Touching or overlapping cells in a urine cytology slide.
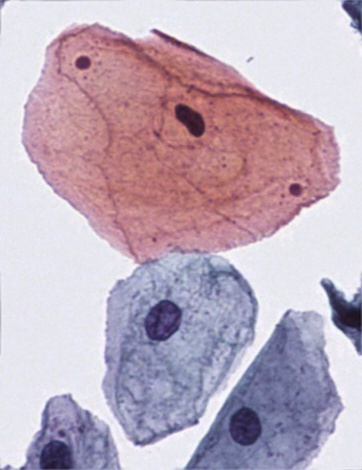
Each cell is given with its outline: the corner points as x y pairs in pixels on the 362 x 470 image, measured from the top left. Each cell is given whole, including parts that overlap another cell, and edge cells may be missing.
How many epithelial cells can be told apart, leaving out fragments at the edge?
In this view: 3 superficial squamous cells.
Superficial squamous cell at [25 103 23 147 42 177 60 198 65 199 88 220 94 232 115 250 138 263 154 263 173 253 219 253 266 239 293 221 305 208 325 199 341 181 341 153 332 126 305 111 287 107 267 97 233 67 221 63 194 45 157 29 150 30 137 41 101 23 74 23 64 28 47 45 43 71]
Superficial squamous cell at [221 256 171 253 139 266 128 277 115 283 110 290 105 316 103 359 107 371 103 379 103 393 111 413 122 426 125 435 136 445 152 445 167 435 197 425 210 399 227 385 254 343 259 313 257 297 241 273]
Superficial squamous cell at [315 311 289 311 281 317 273 335 262 346 215 417 209 433 190 460 189 468 303 469 317 459 322 445 334 433 337 417 343 409 329 373 329 361 325 352 325 319]